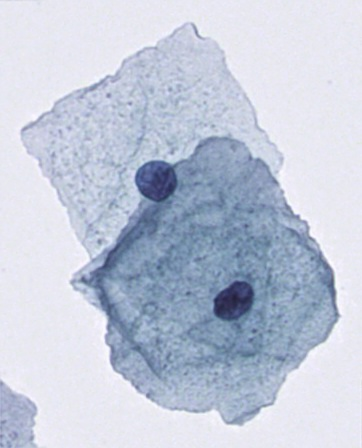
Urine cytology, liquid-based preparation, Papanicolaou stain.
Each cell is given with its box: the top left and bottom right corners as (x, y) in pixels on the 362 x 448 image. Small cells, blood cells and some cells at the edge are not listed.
1. Superficial squamous cell: (21, 22), (283, 270)
2. Superficial squamous cell: (71, 138), (339, 426)
In this view: 2 superficial squamous cells.